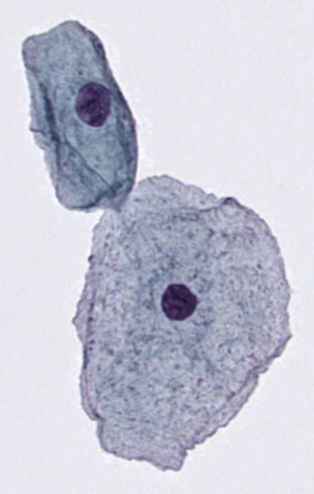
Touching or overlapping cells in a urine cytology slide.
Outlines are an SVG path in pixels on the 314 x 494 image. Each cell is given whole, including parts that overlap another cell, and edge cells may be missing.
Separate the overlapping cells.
2 superficial squamous cells.
- d="M67 21L47 33L32 35L23 42L21 53L31 93L29 128L33 139L45 155V167L62 206L72 211L116 209L129 197L137 177L139 147L135 120L107 63L101 39L79 21Z": superficial squamous epithelial cell
- d="M155 175L136 182L128 196L104 212L93 227L87 277L75 309L73 325L83 347V364L79 377L81 407L97 425L99 445L104 451L116 457L147 461L164 471H179L191 447L210 438L217 429L236 416L253 395L264 371L286 348L291 338L287 317L291 289L281 250L271 229L255 211L234 197H217L199 187L185 185L173 177Z": superficial squamous epithelial cell